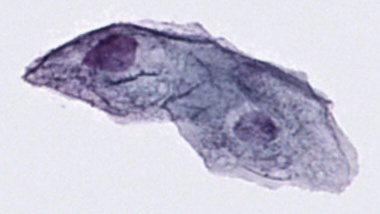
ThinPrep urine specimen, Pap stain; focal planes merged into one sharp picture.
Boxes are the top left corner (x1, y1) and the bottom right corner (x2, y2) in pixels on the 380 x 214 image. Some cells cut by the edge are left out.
Superficial squamous cells: x1=22, y1=21, x2=244, y2=125; x1=168, y1=39, x2=358, y2=193
In this view: 2 superficial squamous cells.